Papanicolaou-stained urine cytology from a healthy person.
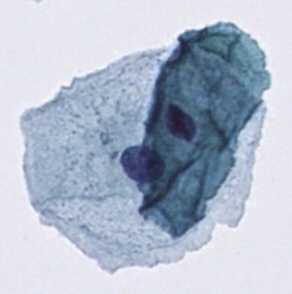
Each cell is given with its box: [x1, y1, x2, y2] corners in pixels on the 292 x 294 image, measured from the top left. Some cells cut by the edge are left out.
1. Superficial squamous cell: [122, 23, 272, 239]
2. Superficial squamous cell: [20, 47, 266, 273]
Cells identified: 2 superficial squamous cells.